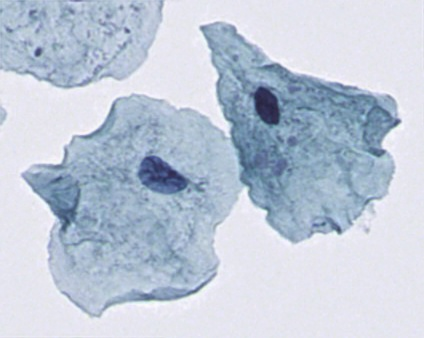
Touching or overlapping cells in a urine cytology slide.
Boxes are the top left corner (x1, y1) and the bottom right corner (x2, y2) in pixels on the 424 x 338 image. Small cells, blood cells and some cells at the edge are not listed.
- x1=200, y1=21, x2=400, y2=243: superficial squamous epithelial cell
- x1=22, y1=95, x2=245, y2=317: superficial squamous epithelial cell
In this view: 2 superficial squamous cells.